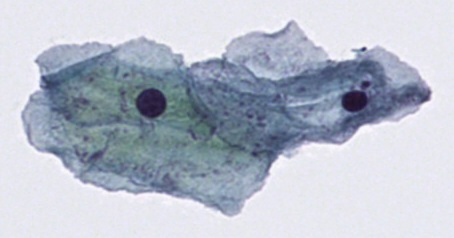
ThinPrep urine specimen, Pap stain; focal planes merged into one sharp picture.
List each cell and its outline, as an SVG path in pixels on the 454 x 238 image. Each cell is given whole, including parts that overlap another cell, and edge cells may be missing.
Superficial squamous epithelial cell at d="M186 71L187 95L208 119L217 137L248 153L285 159L293 157L302 145L339 146L349 142L363 127L398 123L420 112L422 105L429 103L433 90L419 73L402 63L388 47L357 54L350 61L332 59L324 50L311 43L295 22H288L275 33L253 32L241 35L229 44L223 59L196 61Z"
Superficial squamous epithelial cell at d="M36 58L40 74L34 93L21 114L23 134L32 148L57 156L79 183L92 188L132 194L169 195L215 208L231 216L243 208L250 194L264 185L267 170L274 159L308 132L307 124L289 112L280 93H251L216 80L199 78L188 72L181 53L172 52L169 46L145 36H137L113 47L109 43L90 41L82 45L52 48Z"
2 superficial squamous cells.